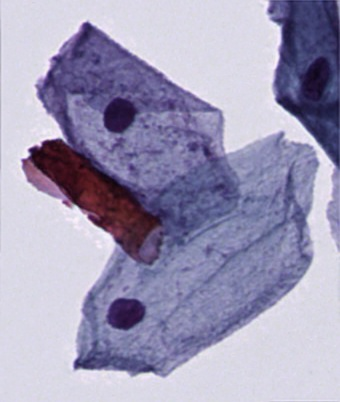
ThinPrep urine specimen, Pap stain; focal planes merged into one sharp picture.
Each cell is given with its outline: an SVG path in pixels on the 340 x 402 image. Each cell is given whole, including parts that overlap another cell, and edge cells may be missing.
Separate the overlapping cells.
3 superficial squamous cells.
- d="M305 1L295 4L280 25L282 36L278 63L272 79V94L278 105L297 118L331 160L340 161L338 4L332 1Z": superficial squamous cell
- d="M64 39L59 51L51 57L49 68L37 76L35 86L43 97L47 111L61 124L79 159L91 167L116 196L139 204L156 223L160 235L167 239L197 230L208 221L220 219L234 210L240 200L239 175L229 164L226 155L225 111L175 80L156 72L148 62L126 51L95 23H83L74 35Z": superficial squamous cell
- d="M313 146L302 141H290L282 134L275 133L234 153L216 155L204 160L162 190L138 222L120 228L115 235L118 250L112 253L104 271L82 302V319L76 336L75 369H112L133 375L154 373L166 377L183 362L243 327L286 295L300 281L312 263L314 255L308 226V214L314 202V178L318 168V153Z": superficial squamous cell